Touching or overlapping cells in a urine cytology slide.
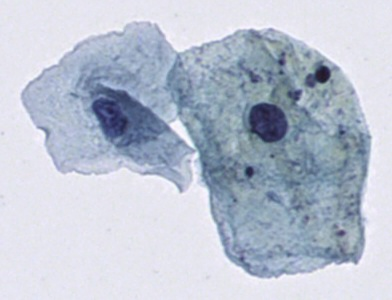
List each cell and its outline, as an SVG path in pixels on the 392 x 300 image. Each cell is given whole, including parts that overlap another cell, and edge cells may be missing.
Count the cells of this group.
In this view: 2 superficial squamous cells.
- d="M25 88L22 104L35 125L45 133L47 152L60 172L102 176L129 168L136 174L168 178L181 190H188L191 186L192 149L176 134L170 123L181 106L188 102L192 92V80L174 48L166 42L160 28L153 23L130 22L121 32H110L82 40L58 64L44 71Z": superficial squamous cell
- d="M178 54L168 74L167 84L176 103L178 118L198 152V174L210 192V212L226 256L236 266L258 278L308 274L324 266L354 264L360 260L366 244L362 200L366 190L372 140L360 102L344 72L308 44L274 28L239 30L228 38L195 46Z": superficial squamous cell